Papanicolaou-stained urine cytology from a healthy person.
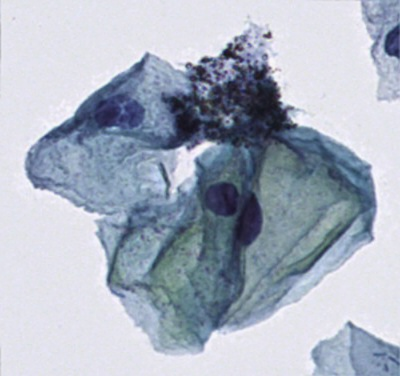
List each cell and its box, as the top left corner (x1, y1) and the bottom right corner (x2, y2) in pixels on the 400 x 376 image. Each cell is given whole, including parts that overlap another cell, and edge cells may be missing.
Superficial squamous cells: x1=24, y1=54, x2=206, y2=216; x1=122, y1=110, x2=376, y2=354; x1=96, y1=179, x2=258, y2=356
In this view: 3 superficial squamous cells.